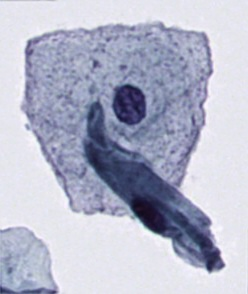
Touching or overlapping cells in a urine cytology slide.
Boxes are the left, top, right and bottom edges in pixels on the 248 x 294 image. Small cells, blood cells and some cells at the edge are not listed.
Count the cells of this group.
Cells identified: 2 superficial squamous cells.
1. Superficial squamous cell: left=22, top=21, right=214, bottom=215
2. Superficial squamous cell: left=84, top=101, right=225, bottom=271